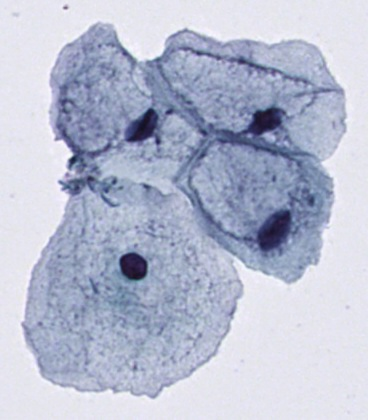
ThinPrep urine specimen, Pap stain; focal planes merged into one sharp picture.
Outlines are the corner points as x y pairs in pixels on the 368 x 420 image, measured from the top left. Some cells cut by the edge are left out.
- [150 62 150 83 154 98 202 133 203 153 214 144 239 142 278 156 321 162 333 154 346 132 346 96 342 86 330 74 321 52 312 43 303 40 282 40 277 44 264 44 256 40 220 42 197 32 182 30 172 34 159 59]: superficial squamous cell
- [90 27 59 50 53 65 49 115 55 138 59 142 67 143 76 152 95 181 122 177 141 183 191 208 192 170 198 155 208 142 208 132 151 67 127 51 117 37 117 31 104 24]: superficial squamous cell
- [205 130 204 144 180 181 180 190 192 203 200 226 228 252 250 267 275 276 287 284 294 284 308 267 318 262 322 252 322 234 334 204 334 181 320 160 310 153 247 134]: superficial squamous cell
- [71 178 67 187 70 198 61 224 30 276 26 314 22 323 26 346 35 356 41 374 52 384 83 392 112 390 156 398 166 387 190 376 196 368 211 359 228 334 236 306 244 291 236 262 212 219 181 188 174 192 163 192 148 184 128 182 115 176 104 176 95 180]: superficial squamous cell
Cells identified: 4 superficial squamous cells.